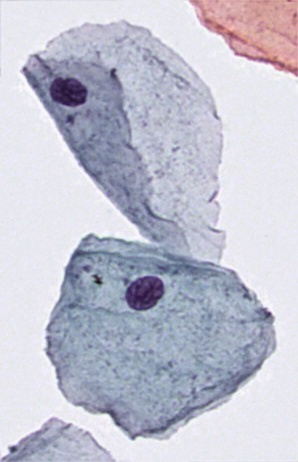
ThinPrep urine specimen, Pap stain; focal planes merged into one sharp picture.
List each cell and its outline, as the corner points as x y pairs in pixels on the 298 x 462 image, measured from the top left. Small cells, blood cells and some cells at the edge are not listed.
- [195 3 195 13 201 25 221 37 232 52 243 59 266 63 284 73 296 72 295 1 239 0]: superficial squamous cell
- [51 39 41 53 35 53 26 60 23 75 35 89 38 99 52 117 79 165 141 235 168 256 183 261 217 265 227 245 227 236 219 228 219 165 223 156 223 129 207 85 181 57 145 27 131 25 126 21 115 21 109 25 86 23]: superficial squamous cell
- [85 236 77 245 65 268 59 299 53 307 45 333 45 351 55 365 58 389 63 397 81 409 109 416 129 438 169 440 193 417 225 403 254 377 276 348 274 315 266 310 254 292 243 285 233 269 169 253 144 241]: superficial squamous cell
In this view: 3 superficial squamous cells.